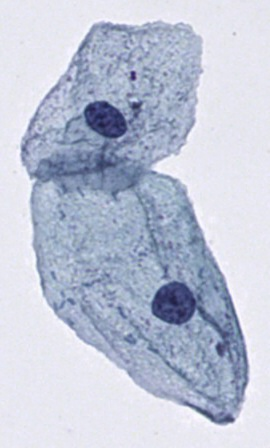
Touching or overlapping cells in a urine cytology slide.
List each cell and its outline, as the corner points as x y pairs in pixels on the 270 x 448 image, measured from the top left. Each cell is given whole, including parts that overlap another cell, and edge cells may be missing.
1. Superficial squamous epithelial cell: [187 24 151 22 143 26 126 26 99 22 91 28 81 42 69 70 45 96 25 132 25 138 21 142 21 160 25 170 37 182 50 180 59 182 70 190 114 194 137 183 159 160 181 150 195 122 203 49 200 37]
2. Superficial squamous epithelial cell: [65 150 43 168 31 190 35 265 46 300 57 316 69 324 80 339 101 351 153 395 188 406 221 426 233 424 243 406 249 381 249 360 225 278 205 244 186 188 175 177 155 172 136 162 92 154 79 148]
In this view: 2 superficial squamous cells.